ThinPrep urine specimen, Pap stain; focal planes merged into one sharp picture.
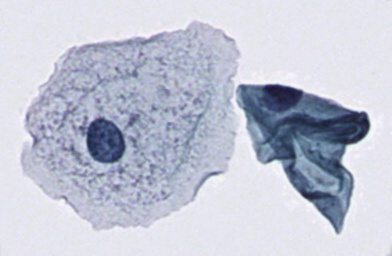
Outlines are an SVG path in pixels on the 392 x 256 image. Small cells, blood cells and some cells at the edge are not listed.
1. Superficial squamous cell: d="M218 28L204 22H192L182 30H170L146 38L110 40L70 49L61 57L52 78L42 86L27 110L24 124L32 136V142L22 151V168L25 175L33 179L50 198L64 200L78 216L98 230L117 227L143 228L186 206L209 177L227 170L236 146L238 116L232 104V92L240 51L233 39Z"
2. Superficial squamous cell: d="M236 90V103L246 117V128L255 156L264 164L285 162L300 154H307L321 163L333 165L342 160V154L347 146L361 141L370 129V122L364 113L347 110L334 101L308 94L296 86L242 84Z"
3. Superficial squamous cell: d="M280 132L276 136V142L294 185L323 211L336 230L341 231L352 207L355 188L353 174L335 162L310 138L290 130Z"
3 superficial squamous cells.